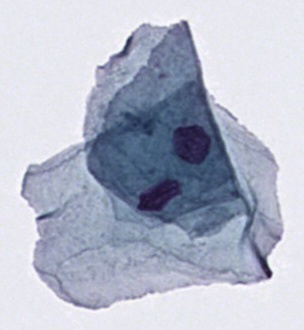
Touching or overlapping cells in a urine cytology slide.
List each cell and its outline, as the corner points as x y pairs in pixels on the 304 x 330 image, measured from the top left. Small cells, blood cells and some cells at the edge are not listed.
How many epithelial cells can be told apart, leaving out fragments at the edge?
2 superficial squamous cells.
Superficial squamous epithelial cell at [144 25 136 29 121 52 100 65 94 73 94 89 88 97 84 123 86 167 91 176 116 197 120 203 120 211 126 218 140 223 176 225 192 229 204 214 226 201 233 193 234 171 210 115 210 95 202 83 202 67 189 24 178 21 166 27]
Superficial squamous epithelial cell at [268 147 242 126 229 110 212 103 202 89 181 89 134 121 116 125 87 144 68 147 48 161 32 164 26 169 20 190 22 197 36 211 38 242 34 247 34 268 44 283 62 300 95 311 106 309 124 299 136 299 192 285 249 285 268 280 272 275 268 257 281 239 284 229 276 191 278 163]